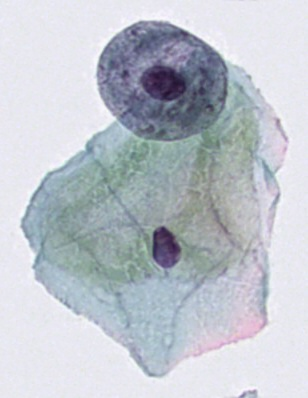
Urine cytology, liquid-based preparation, Papanicolaou stain.
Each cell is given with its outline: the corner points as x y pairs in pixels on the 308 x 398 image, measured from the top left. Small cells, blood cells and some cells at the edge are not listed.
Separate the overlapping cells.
In this view: 2 superficial squamous cells.
Superficial squamous cell at [114 37 98 61 96 82 100 96 109 110 132 133 146 139 173 141 204 131 217 118 228 91 228 67 210 46 166 21 139 21]
Superficial squamous cell at [195 48 191 52 186 64 171 83 149 95 94 136 84 153 70 159 63 168 49 173 21 223 24 234 33 244 33 273 46 290 86 321 122 343 146 372 155 377 171 373 205 352 213 353 229 341 242 336 258 335 268 322 274 216 281 201 281 189 273 174 285 163 290 138 250 77 209 50]